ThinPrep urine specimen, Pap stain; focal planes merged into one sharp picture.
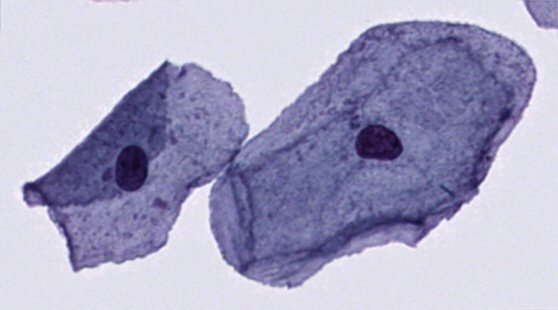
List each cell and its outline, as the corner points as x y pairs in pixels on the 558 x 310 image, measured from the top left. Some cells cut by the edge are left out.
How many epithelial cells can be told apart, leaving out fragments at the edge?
In this view: 2 superficial squamous cells.
- [526 50 507 37 471 23 402 21 376 25 361 34 296 102 237 151 224 172 211 185 209 225 223 258 237 272 263 285 298 287 325 263 338 257 389 243 420 243 430 230 442 220 453 216 458 208 476 196 495 161 495 155 523 115 537 79 534 63]: superficial squamous cell
- [232 86 221 79 215 79 197 63 177 65 167 61 125 95 118 106 64 160 37 181 24 185 21 194 25 203 48 209 51 221 67 245 69 264 73 270 84 271 101 263 124 263 145 257 165 247 169 231 190 193 218 176 236 157 249 136 244 103]: superficial squamous cell